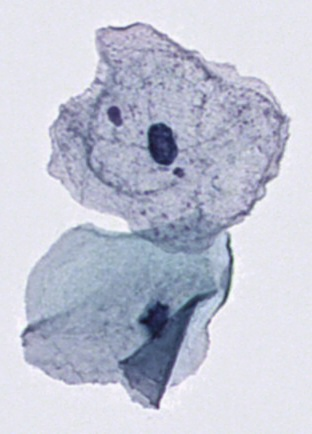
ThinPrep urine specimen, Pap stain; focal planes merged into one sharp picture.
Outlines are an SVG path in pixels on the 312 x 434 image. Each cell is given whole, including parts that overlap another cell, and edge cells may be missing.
1. Superficial squamous epithelial cell: d="M102 27L94 37L98 49L94 81L86 91L66 101L58 113V119L52 123V155L46 169L49 175L62 183L81 205L92 211L123 219L134 235L145 238L166 253L197 255L208 248L223 230L245 220L251 208L264 197L268 181L280 173V162L288 141L290 122L270 87L256 77L240 75L232 64L210 63L200 53L180 47L177 42L145 23L124 27Z"
2. Superficial squamous epithelial cell: d="M229 234L216 221L199 213L131 233L104 231L92 223H82L68 229L34 265L26 281L24 305L28 326L22 332L25 361L50 377L72 385L120 381L132 400L146 409H158L169 385L193 375L208 353V326L229 295L234 273V256Z"
Cells identified: 2 superficial squamous cells.